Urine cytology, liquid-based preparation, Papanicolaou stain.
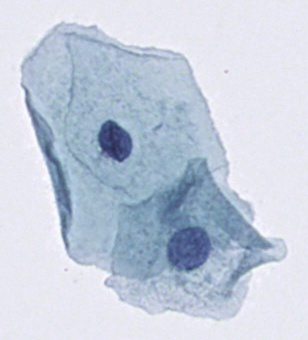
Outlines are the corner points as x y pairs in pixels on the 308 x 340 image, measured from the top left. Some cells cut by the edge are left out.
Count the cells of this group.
In this view: 2 superficial squamous cells.
Superficial squamous cell at [59 24 24 58 20 77 26 94 27 110 56 191 65 248 72 259 84 266 96 266 125 278 151 278 169 266 172 260 172 243 191 228 192 218 188 207 196 195 214 188 227 202 233 204 233 196 224 186 228 175 224 147 213 126 207 102 196 85 190 65 182 54 160 48 124 46 95 26 69 22]
Superficial squamous cell at [196 160 189 165 176 186 123 210 116 231 112 274 106 284 121 299 149 314 161 314 172 310 198 318 228 320 237 315 242 308 250 286 250 275 255 267 284 260 286 246 282 240 260 236 250 222 249 208 222 187 208 164]